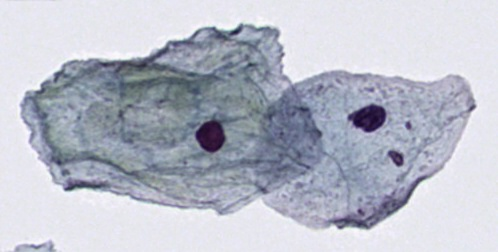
Urine cytology, liquid-based preparation, Papanicolaou stain.
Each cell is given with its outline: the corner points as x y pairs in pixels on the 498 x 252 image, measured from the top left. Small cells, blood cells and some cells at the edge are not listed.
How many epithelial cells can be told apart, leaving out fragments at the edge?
2 superficial squamous cells.
Superficial squamous epithelial cell at [321 141 307 105 283 72 283 48 279 32 273 26 243 24 229 32 206 27 197 30 187 40 171 40 153 56 139 60 72 60 61 66 39 89 26 94 21 104 21 117 31 130 29 144 45 162 53 180 62 188 111 192 141 202 179 208 206 208 222 216 232 215 309 171 319 160]
Superficial squamous epithelial cell at [463 77 451 74 435 82 417 82 395 76 351 74 334 70 295 83 263 117 261 142 255 160 261 200 283 216 293 218 312 230 326 230 331 226 372 229 403 208 416 186 440 172 453 154 467 121 475 110 471 88]